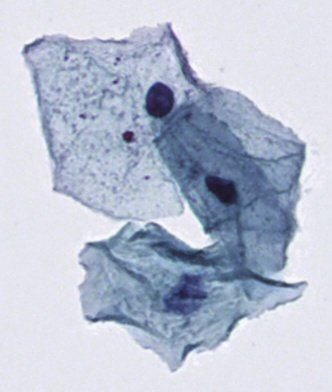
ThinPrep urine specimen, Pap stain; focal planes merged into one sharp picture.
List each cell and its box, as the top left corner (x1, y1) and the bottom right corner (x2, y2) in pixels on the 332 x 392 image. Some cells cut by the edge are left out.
- x1=22, y1=24, x2=242, y2=222: superficial squamous epithelial cell
- x1=156, y1=88, x2=306, y2=276: superficial squamous epithelial cell
- x1=78, y1=222, x2=308, y2=370: superficial squamous epithelial cell
In this view: 3 superficial squamous cells.